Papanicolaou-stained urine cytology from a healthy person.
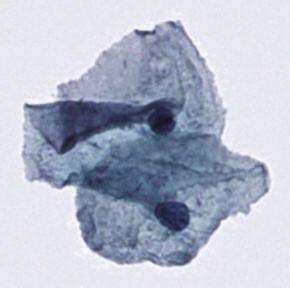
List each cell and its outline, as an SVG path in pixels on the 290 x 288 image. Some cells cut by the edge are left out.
1. Superficial squamous epithelial cell: d="M181 23L170 20L151 30L133 31L107 48L98 57L95 66L80 79L60 84L55 101L49 104H27L23 108L22 157L29 181L47 182L55 188L80 186L115 198L156 202L181 188L213 184L225 176L229 150L221 142L225 127L223 103L217 94L209 66Z"
2. Superficial squamous epithelial cell: d="M271 176L265 165L226 149L215 136H136L117 142L102 163L81 176L75 194V212L82 237L97 255L116 264L151 262L164 268H182L194 260L222 221L230 216L245 214L253 208L254 203L268 192Z"
2 superficial squamous cells.